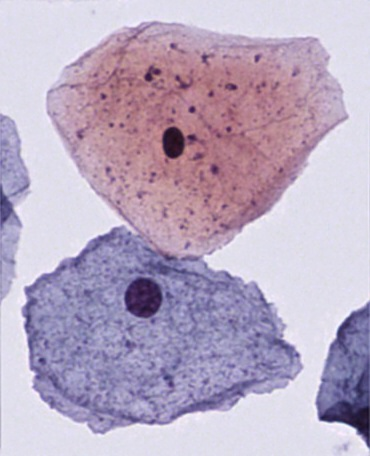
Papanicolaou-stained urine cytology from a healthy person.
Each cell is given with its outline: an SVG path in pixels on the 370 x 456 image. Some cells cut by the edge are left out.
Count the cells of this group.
In this view: 2 superficial squamous cells.
1. Superficial squamous cell: d="M317 39L249 38L235 34H219L185 24L141 22L136 26L111 32L99 44L65 66L59 74L58 82L45 96V108L55 132L77 170L97 196L129 224L153 251L167 260L203 258L225 246L245 225L271 210L283 192L305 170L311 150L327 132L346 120L347 110L341 87L329 74V52Z"
2. Superficial squamous cell: d="M21 308L29 340V366L33 371L35 392L63 415L98 433L131 424H168L190 412L229 410L247 394H265L285 387L294 381L303 369L298 350L285 337V326L278 310L255 282L241 280L233 274L215 270L203 258H172L153 248L148 241L125 226L109 230L91 240L78 255L64 259L56 269L39 276L27 288V300Z"